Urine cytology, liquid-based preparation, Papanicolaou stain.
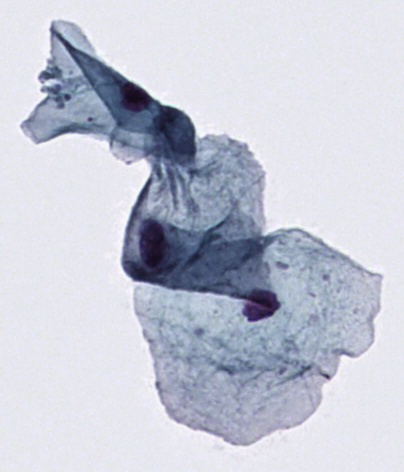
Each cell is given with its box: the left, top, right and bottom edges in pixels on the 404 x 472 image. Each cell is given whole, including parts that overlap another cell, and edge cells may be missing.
Superficial squamous cells: left=22, top=20, right=196, bottom=162; left=122, top=134, right=268, bottom=298; left=134, top=226, right=382, bottom=446
Cells identified: 3 superficial squamous cells.